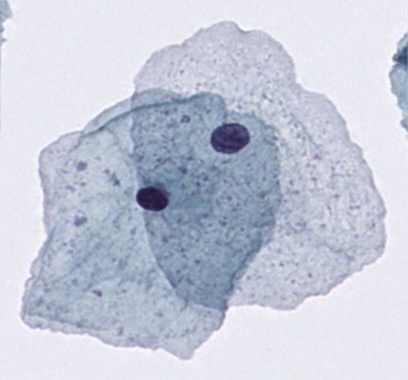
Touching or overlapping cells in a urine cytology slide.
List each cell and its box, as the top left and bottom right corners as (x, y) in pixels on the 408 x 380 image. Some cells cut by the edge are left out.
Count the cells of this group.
In this view: 2 superficial squamous cells.
Superficial squamous epithelial cell at (126, 22), (386, 310)
Superficial squamous epithelial cell at (21, 90), (282, 360)